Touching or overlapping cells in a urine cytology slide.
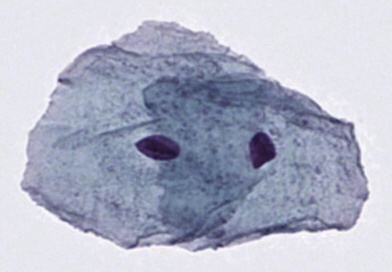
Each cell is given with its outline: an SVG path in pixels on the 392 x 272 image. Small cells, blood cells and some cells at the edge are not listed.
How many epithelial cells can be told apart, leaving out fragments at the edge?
2 superficial squamous cells.
- d="M175 22L150 20L108 46H96L82 52L59 74L58 84L52 92L48 108L28 138V164L22 177L23 190L42 208L82 232L96 234L130 250L143 246L183 243L220 226L229 217L234 206L247 197L272 153V143L264 129L268 81L262 70L248 57L224 48L211 34L186 30Z": superficial squamous cell
- d="M152 90L150 104L154 124L143 137L142 146L158 160L164 182V194L160 200L161 216L174 242L180 247L192 252H201L260 240L272 234L350 230L357 222L360 210L368 199V182L362 170L354 126L348 121L330 117L312 98L268 78L227 76L210 82H183L158 86Z": superficial squamous cell